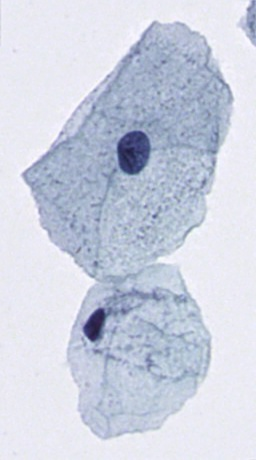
Urine cytology, liquid-based preparation, Papanicolaou stain.
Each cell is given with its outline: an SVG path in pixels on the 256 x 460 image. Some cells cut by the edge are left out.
- d="M182 22H155L150 25L117 67L76 108L47 153L22 174V180L30 186L38 204L40 223L51 240L72 256L83 271L100 282H110L116 286L132 284L148 266L177 251L186 235L206 218V197L214 182L218 150L230 128L234 98L206 38Z": superficial squamous epithelial cell
- d="M166 262L144 266L129 275L98 280L88 290L78 310V317L70 332L68 366L80 394V416L86 426L100 439L109 440L122 434L152 432L158 429L165 419L179 411L187 399L193 397L210 370L212 340L201 310L188 293L177 267Z": superficial squamous epithelial cell
Cells identified: 2 superficial squamous cells.